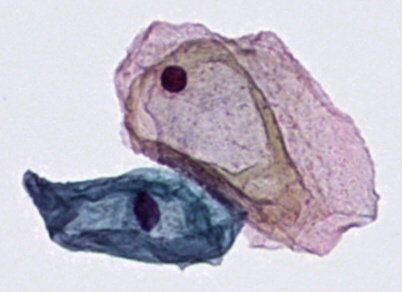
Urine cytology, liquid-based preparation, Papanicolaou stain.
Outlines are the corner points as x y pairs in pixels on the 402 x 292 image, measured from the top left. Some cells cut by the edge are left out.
- [133 40 131 50 119 66 115 77 117 96 123 107 124 141 135 152 179 173 239 213 249 228 249 242 253 247 263 250 287 248 300 254 325 256 332 251 344 233 352 228 367 226 377 218 379 198 375 189 375 168 354 120 331 102 323 88 300 65 277 34 265 30 230 40 194 22 156 22]: superficial squamous cell
- [245 223 245 206 231 180 209 164 197 160 181 160 169 170 139 168 124 176 66 184 48 182 33 172 27 172 23 176 24 188 43 216 50 238 73 252 107 254 133 262 171 264 177 268 189 268 195 264 219 266]: superficial squamous cell
2 superficial squamous cells.